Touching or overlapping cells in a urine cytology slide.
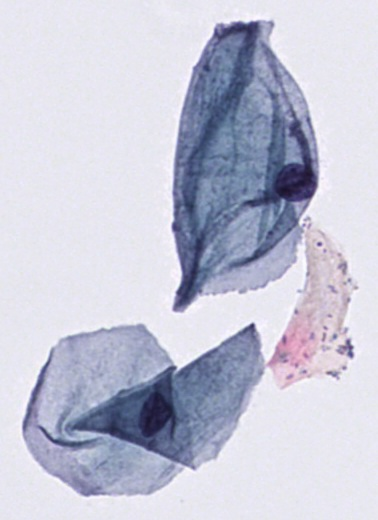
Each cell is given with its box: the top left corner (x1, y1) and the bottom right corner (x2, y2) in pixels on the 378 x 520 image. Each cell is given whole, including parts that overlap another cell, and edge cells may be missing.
1. Superficial squamous cell: x1=173, y1=20, x2=319, y2=312
2. Superficial squamous cell: x1=23, y1=321, x2=265, y2=498
2 superficial squamous cells.